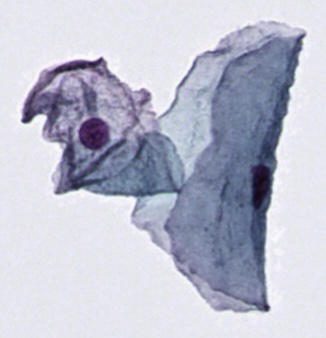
Papanicolaou-stained urine cytology from a healthy person.
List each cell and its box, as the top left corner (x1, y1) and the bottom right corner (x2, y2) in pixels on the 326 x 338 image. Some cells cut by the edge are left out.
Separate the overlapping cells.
In this view: 2 superficial squamous cells.
1. Superficial squamous cell: x1=21, y1=59, x2=185, y2=198
2. Superficial squamous cell: x1=105, y1=21, x2=305, y2=313